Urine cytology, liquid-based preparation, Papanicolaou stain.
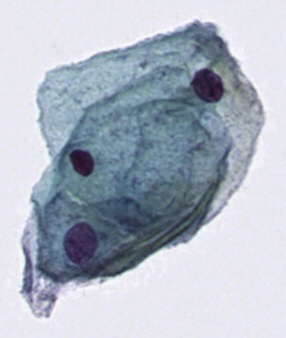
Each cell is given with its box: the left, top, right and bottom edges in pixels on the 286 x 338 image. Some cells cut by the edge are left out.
Superficial squamous cells: left=37, top=21, right=265, bottom=223; left=23, top=91, right=231, bottom=317
In this view: 2 superficial squamous cells.